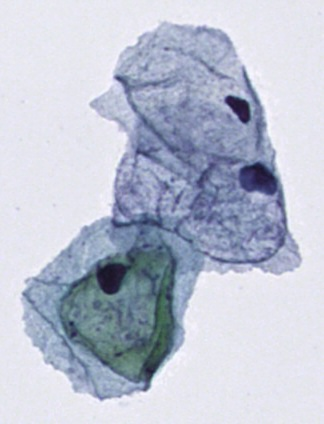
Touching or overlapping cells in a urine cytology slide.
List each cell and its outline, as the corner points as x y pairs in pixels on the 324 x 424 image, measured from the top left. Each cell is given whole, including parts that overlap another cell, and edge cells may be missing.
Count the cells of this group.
2 superficial squamous cells.
Superficial squamous cell at [166 22 144 34 133 47 122 52 114 71 113 88 93 102 97 112 120 126 128 136 126 151 118 163 114 178 112 213 118 241 126 252 135 254 158 247 165 236 170 235 170 254 184 267 198 270 203 268 220 274 244 274 253 270 269 274 287 274 302 264 302 254 288 229 284 190 276 170 276 154 268 138 264 110 244 66 241 65 231 40 222 31 208 26 180 26]
Superficial squamous cell at [151 216 134 220 103 218 88 225 38 276 30 278 22 290 25 331 44 360 70 378 76 392 90 394 102 400 144 392 149 388 154 375 184 343 184 312 196 278 202 270 202 258 190 242 164 226 158 218]